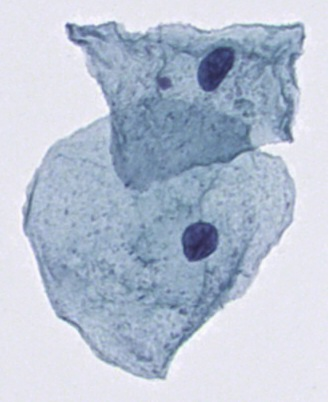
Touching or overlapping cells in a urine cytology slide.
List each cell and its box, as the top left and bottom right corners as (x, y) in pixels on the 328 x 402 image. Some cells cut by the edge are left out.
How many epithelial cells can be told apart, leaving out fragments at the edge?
2 superficial squamous cells.
Superficial squamous cells: (66, 21), (306, 191); (22, 97), (296, 380)